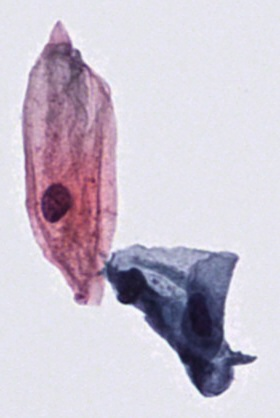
ThinPrep urine specimen, Pap stain; focal planes merged into one sharp picture.
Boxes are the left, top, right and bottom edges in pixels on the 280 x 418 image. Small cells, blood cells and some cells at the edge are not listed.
- left=22, top=23, right=118, bottom=305: superficial squamous cell
- left=104, top=245, right=256, bottom=397: superficial squamous cell
Cells identified: 2 superficial squamous cells.